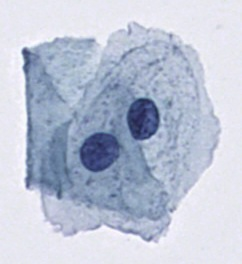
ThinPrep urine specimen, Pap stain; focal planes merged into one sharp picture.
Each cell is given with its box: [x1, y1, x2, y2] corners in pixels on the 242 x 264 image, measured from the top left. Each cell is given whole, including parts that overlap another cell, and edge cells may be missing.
- [43, 22, 221, 232]: superficial squamous cell
- [22, 34, 173, 236]: superficial squamous cell
Cells identified: 2 superficial squamous cells.